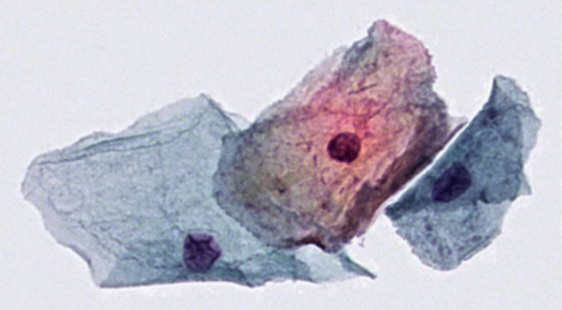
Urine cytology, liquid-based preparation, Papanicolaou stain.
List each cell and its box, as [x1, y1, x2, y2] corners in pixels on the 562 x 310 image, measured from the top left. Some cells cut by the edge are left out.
- [213, 19, 455, 251]: superficial squamous cell
- [386, 75, 541, 271]: superficial squamous cell
- [21, 95, 371, 289]: superficial squamous cell
3 superficial squamous cells.